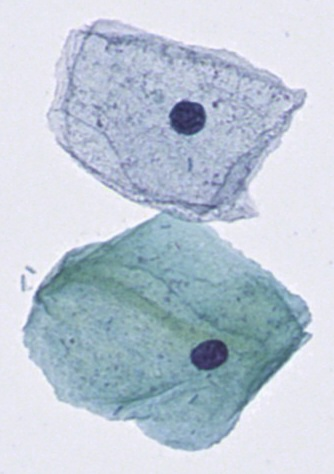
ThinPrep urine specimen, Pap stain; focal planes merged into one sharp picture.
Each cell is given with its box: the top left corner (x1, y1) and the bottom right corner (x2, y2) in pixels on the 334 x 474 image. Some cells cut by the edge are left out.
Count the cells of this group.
Cells identified: 2 superficial squamous cells.
Superficial squamous epithelial cell at x1=47, y1=19, x2=305, y2=223
Superficial squamous epithelial cell at x1=23, y1=209, x2=311, y2=451